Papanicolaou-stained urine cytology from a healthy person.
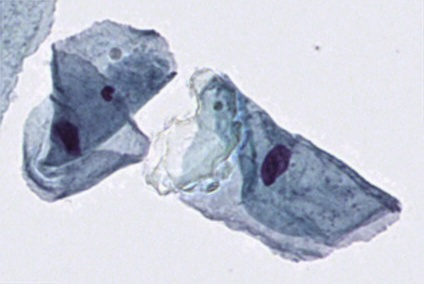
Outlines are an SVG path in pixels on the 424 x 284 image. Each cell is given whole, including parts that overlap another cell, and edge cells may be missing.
Superficial squamous cell at d="M153 31L134 29L104 20L100 24L90 25L81 34L52 43L53 89L28 114L23 125V171L29 187L42 198L56 201L97 189L114 172L148 157L149 141L140 132L135 115L157 92L178 76V67L171 55L170 46Z"
Superficial squamous cell at d="M203 88L200 128L184 156L179 186L181 201L208 221L223 224L231 231L261 241L268 251L292 262L310 263L326 260L354 243L371 242L400 220L404 212L401 199L374 188L357 171L335 156L320 151L301 135L289 133L241 92L226 74L220 73Z"
In this view: 2 superficial squamous cells.